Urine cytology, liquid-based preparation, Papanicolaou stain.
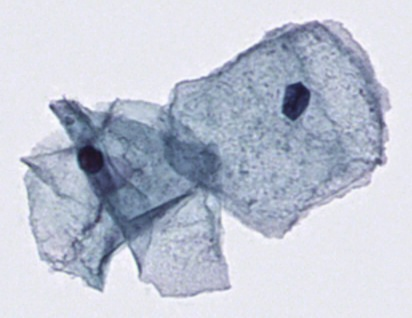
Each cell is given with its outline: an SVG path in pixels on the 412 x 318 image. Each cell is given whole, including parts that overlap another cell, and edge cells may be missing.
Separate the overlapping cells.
In this view: 3 superficial squamous cells.
- d="M334 19L287 23L276 27L257 44L208 76L181 81L170 91L162 128L164 153L168 163L179 174L215 195L224 209L241 223L265 237H284L312 210L328 201L344 197L353 189L368 185L375 169L386 163L384 147L388 140V129L384 123V115L390 109V98L377 81L365 50L356 43L348 29Z": superficial squamous epithelial cell
- d="M53 99L50 102L51 111L62 120L77 147L94 193L135 261L138 279L151 284L161 298H186L204 290H231L230 272L224 255L223 166L218 147L214 144H196L152 130L134 119L115 114L94 113L88 107L63 97Z": superficial squamous epithelial cell
- d="M153 100L113 99L80 108L31 151L21 155V162L27 169L24 185L29 224L39 259L52 271L77 278L82 286L95 295L101 294L107 269L122 244L136 237H156L165 232L173 224L180 209L198 195L221 166L220 156L209 152L187 125Z": superficial squamous epithelial cell